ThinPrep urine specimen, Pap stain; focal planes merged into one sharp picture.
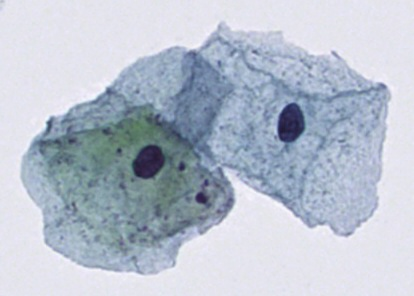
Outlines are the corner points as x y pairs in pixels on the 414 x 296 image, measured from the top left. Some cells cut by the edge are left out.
Superficial squamous epithelial cell at [219 25 199 50 186 54 181 89 169 116 156 124 155 138 163 144 198 151 207 161 231 171 253 190 281 202 307 226 328 226 337 236 349 236 377 208 377 182 383 170 381 150 385 140 387 106 391 99 389 89 380 84 372 84 358 75 338 54 313 56 303 48 287 42 281 33 276 31 239 32 229 25]
Superficial squamous epithelial cell at [199 53 175 46 142 58 121 72 100 97 78 104 67 113 51 118 47 122 47 128 35 136 21 161 21 178 30 197 43 210 43 237 49 247 69 260 89 268 158 274 172 267 182 244 201 236 231 212 235 202 235 190 225 170 209 156 205 147 221 116 229 94 229 84 221 72]
In this view: 2 superficial squamous cells.